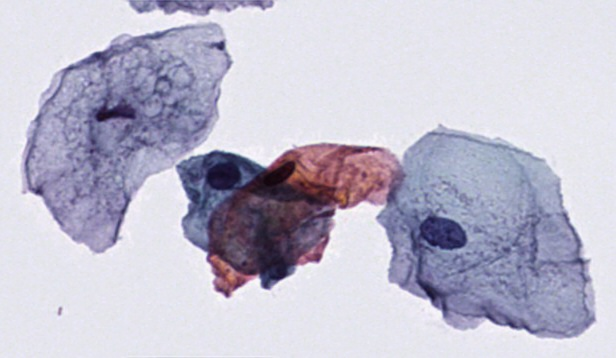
ThinPrep urine specimen, Pap stain; focal planes merged into one sharp picture.
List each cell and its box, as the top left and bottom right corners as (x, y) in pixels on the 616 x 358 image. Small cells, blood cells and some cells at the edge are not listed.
1. Superficial squamous epithelial cell: (22, 23), (232, 253)
2. Superficial squamous epithelial cell: (207, 139), (404, 274)
3. Superficial squamous epithelial cell: (176, 149), (320, 289)
4. Superficial squamous epithelial cell: (378, 127), (596, 339)
Cells identified: 4 superficial squamous cells.